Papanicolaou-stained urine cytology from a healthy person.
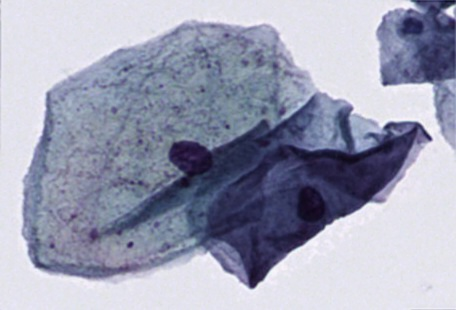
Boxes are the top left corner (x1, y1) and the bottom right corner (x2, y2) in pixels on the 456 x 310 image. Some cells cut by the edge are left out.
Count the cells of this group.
In this view: 2 superficial squamous cells.
Superficial squamous cells: x1=22, y1=21, x2=318, y2=283; x1=190, y1=93, x2=432, y2=287